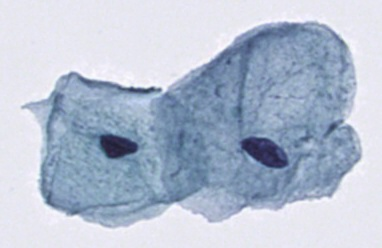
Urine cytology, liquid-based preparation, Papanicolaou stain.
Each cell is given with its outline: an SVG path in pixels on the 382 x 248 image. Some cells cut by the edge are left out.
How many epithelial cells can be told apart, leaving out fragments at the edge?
Cells identified: 2 superficial squamous cells.
1. Superficial squamous cell: d="M326 25L317 22H274L253 27L241 34L212 61L171 84L165 94L158 98L153 106V122L163 161V188L173 202H179L187 211L198 214L209 222H222L243 208L277 210L287 203L299 200L326 198L337 190L343 176L359 162L361 156L359 136L346 124L353 108L357 80L351 51Z"
2. Superficial squamous cell: d="M27 105L43 128L39 192L46 203L57 211L69 216H79L91 224H101L107 228H125L161 215L173 202H180L203 186L207 176V154L202 138L185 106L169 94H163L157 87L127 88L114 82L90 80L81 74L70 72L57 80L49 98L35 100Z"